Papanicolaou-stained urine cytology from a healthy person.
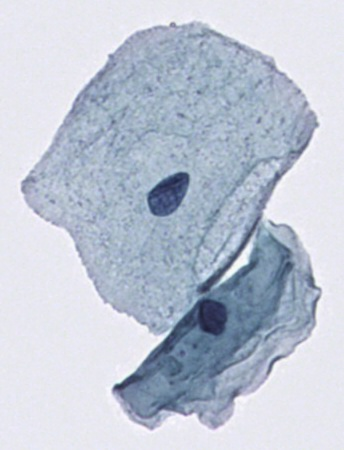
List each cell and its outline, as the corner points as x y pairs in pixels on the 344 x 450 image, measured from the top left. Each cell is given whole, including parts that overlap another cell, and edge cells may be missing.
- [198 21 183 25 160 25 130 35 113 52 104 69 94 75 54 135 53 142 22 182 22 194 32 209 48 222 64 227 73 237 82 263 102 299 120 312 134 317 157 335 168 332 187 316 199 300 211 293 215 284 240 257 262 220 266 203 276 183 296 163 318 125 318 119 304 93 288 75 276 67 274 59]: superficial squamous epithelial cell
- [292 227 281 223 263 224 256 233 246 265 229 279 205 292 192 311 173 328 140 369 113 387 112 397 132 421 148 429 156 429 170 415 190 415 209 428 218 429 234 415 237 399 255 392 268 379 272 367 294 353 308 339 316 327 316 309 322 291 315 281 310 258]: superficial squamous epithelial cell
Cells identified: 2 superficial squamous cells.